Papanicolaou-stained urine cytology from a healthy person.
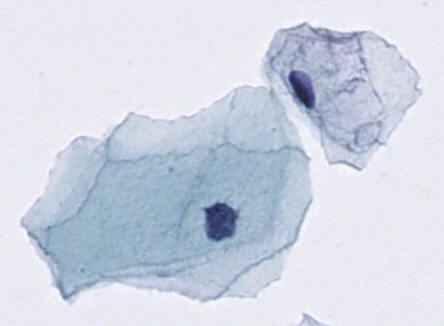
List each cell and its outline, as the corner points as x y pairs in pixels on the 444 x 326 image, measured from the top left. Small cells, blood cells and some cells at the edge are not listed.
Superficial squamous cell at [280 29 273 37 262 61 260 75 272 91 286 93 294 99 315 128 328 162 346 165 358 171 364 169 373 152 385 144 408 107 421 95 419 75 393 44 376 33 344 33 306 23]
Superficial squamous cell at [283 100 268 87 243 85 195 115 178 119 150 119 142 114 130 113 111 130 104 141 93 137 78 137 54 161 46 190 22 220 22 226 33 241 38 255 50 267 54 284 63 298 73 301 92 287 120 283 138 289 180 293 196 301 214 301 221 297 251 299 276 281 282 274 286 254 296 243 304 215 312 203 310 163]
2 superficial squamous cells.